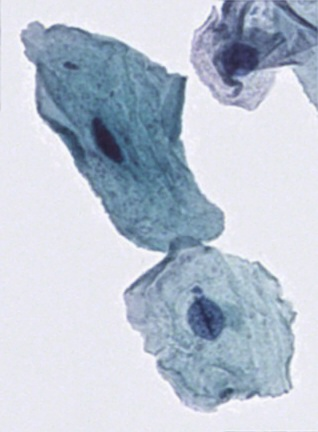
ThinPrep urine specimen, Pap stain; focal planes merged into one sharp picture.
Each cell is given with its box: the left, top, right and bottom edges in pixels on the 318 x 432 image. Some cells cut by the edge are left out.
1. Superficial squamous epithelial cell: left=21, top=24, right=225, bottom=254
2. Superficial squamous epithelial cell: left=123, top=244, right=297, bottom=412
Cells identified: 2 superficial squamous cells.